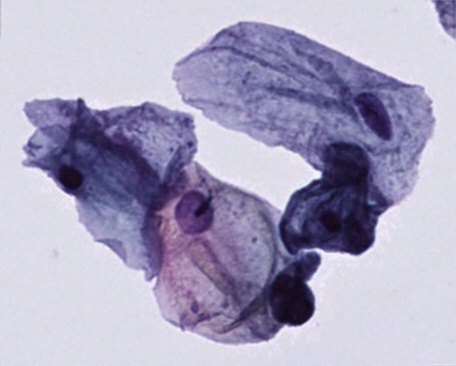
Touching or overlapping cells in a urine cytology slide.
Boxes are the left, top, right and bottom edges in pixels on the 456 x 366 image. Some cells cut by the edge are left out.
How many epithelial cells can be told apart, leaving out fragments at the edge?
4 superficial squamous cells.
1. Superficial squamous epithelial cell: left=172, top=21, right=435, bottom=205
2. Superficial squamous epithelial cell: left=21, top=97, right=196, bottom=282
3. Superficial squamous epithelial cell: left=279, top=141, right=392, bottom=256
4. Superficial squamous epithelial cell: left=143, top=163, right=319, bottom=345